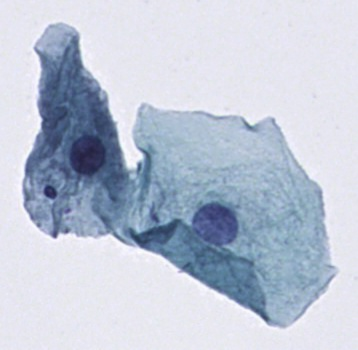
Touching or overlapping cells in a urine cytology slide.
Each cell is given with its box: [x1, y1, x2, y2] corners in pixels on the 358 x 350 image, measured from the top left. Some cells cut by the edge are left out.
- [23, 23, 135, 237]: superficial squamous epithelial cell
- [103, 103, 337, 329]: superficial squamous epithelial cell
2 superficial squamous cells.